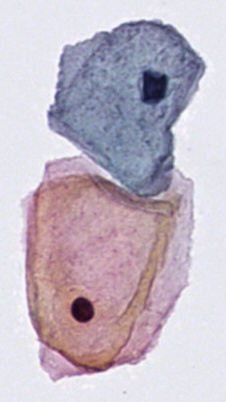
Papanicolaou-stained urine cytology from a healthy person.
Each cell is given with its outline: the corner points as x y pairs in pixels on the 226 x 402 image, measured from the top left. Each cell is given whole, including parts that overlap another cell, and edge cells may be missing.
- [123 23 113 31 102 31 87 41 66 46 59 61 55 100 47 111 47 123 51 131 89 155 130 192 141 197 154 197 166 188 175 170 172 125 193 99 199 79 205 71 205 63 178 30 157 19]: superficial squamous cell
- [171 163 155 169 141 189 131 189 105 176 97 163 88 157 74 155 53 159 45 165 40 184 22 199 21 209 25 217 23 247 27 307 41 343 39 362 52 380 62 381 75 375 99 373 115 365 137 365 157 347 163 327 189 283 191 240 195 229 193 185 190 179 178 172]: superficial squamous cell
In this view: 2 superficial squamous cells.